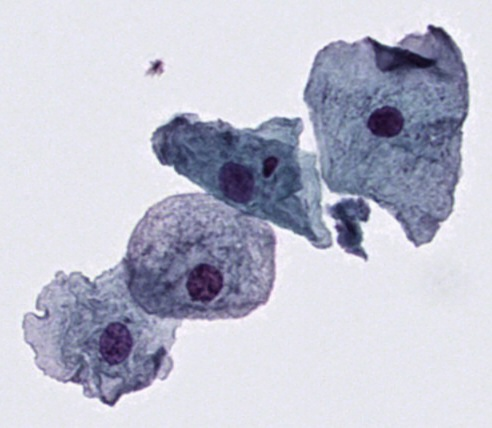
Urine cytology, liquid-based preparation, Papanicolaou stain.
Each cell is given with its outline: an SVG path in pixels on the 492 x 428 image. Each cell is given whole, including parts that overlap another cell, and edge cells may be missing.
- d="M439 26H432L422 34H410L396 46L380 44L372 38L356 42H332L316 54L312 72L304 88V100L318 149L320 173L327 189L347 196H362L376 202L399 221L416 246L428 244L454 210V190L462 174V126L470 110L468 71L461 51L452 36Z": superficial squamous epithelial cell
- d="M153 134L152 148L156 158L216 198L246 214L298 232L320 250L332 244L320 217L322 182L318 173V162L312 154L298 147L302 131L300 121L274 118L256 130H245L234 127L226 120L206 122L193 112H182L172 117Z": superficial squamous epithelial cell
- d="M156 203L132 230L126 249V260L120 264L128 296L139 309L153 316L175 320H238L266 304L272 294L276 278V236L270 224L261 216L209 194H176Z": superficial squamous epithelial cell
- d="M130 258L92 280L84 272L57 273L39 294L34 310L26 312L22 320L24 341L34 350V362L42 372L55 380L77 384L87 397L98 398L108 406H116L124 394L147 388L155 380H162L172 372L174 362L170 351L178 335L180 322L186 318V295L182 285L154 267Z": superficial squamous epithelial cell
Cells identified: 4 superficial squamous cells.